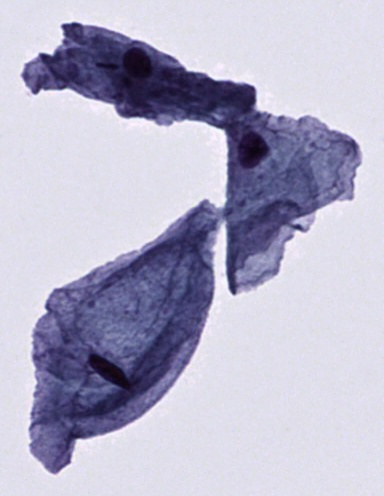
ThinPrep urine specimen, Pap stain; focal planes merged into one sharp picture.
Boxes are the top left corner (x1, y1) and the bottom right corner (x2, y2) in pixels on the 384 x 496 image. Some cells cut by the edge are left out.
- x1=26, y1=22, x2=256, y2=128: superficial squamous cell
- x1=224, y1=110, x2=362, y2=294: superficial squamous cell
- x1=30, y1=202, x2=222, y2=474: superficial squamous cell
In this view: 3 superficial squamous cells.